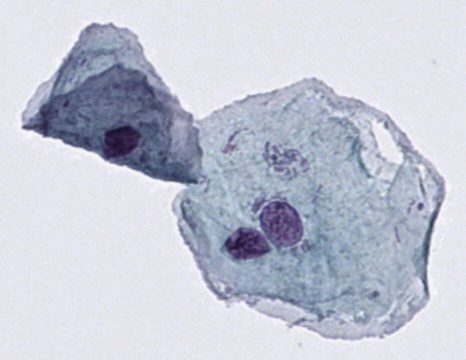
Touching or overlapping cells in a urine cytology slide.
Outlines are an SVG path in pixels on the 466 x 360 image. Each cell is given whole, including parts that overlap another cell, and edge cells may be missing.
1. Superficial squamous epithelial cell: d="M89 25L82 31L56 75L37 88L21 116L22 126L31 132L55 138L75 148L97 152L105 161L117 166H127L158 180L179 184L195 182L201 170L203 150L192 115L177 102L159 74L147 62L135 34L114 24Z"
2. Superficial squamous epithelial cell: d="M197 124L196 132L199 150L197 170L193 180L173 199L171 209L176 216L181 238L192 251L207 288L219 300L229 304L245 302L261 314L281 320L292 328L311 330L334 340H364L390 336L404 327L429 301L427 261L431 252L433 227L445 196V184L441 174L423 156L418 155L406 135L383 112L367 106L357 98L337 96L330 87L316 78H305L279 90L248 96L218 109Z"
In this view: 2 superficial squamous cells.